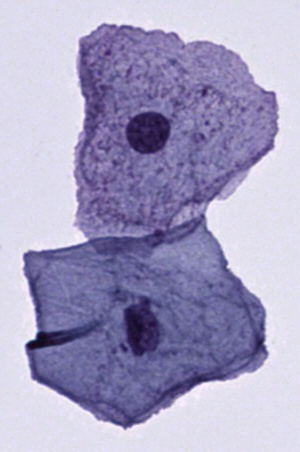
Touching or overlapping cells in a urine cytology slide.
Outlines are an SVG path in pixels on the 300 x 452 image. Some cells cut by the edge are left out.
Superficial squamous epithelial cell at d="M102 24L82 37L78 48V78L81 92L86 99L82 132L74 148L72 172L76 182L78 204L74 222L103 254L146 256L157 246L170 244L203 224L207 203L228 197L238 188L250 168L274 148L278 132V101L275 93L262 89L255 83L244 60L227 48L205 40L186 44L178 34L163 30H141L132 26Z"
Superficial squamous epithelial cell at d="M266 312L262 302L231 271L222 246L201 218L135 238H96L77 246L31 250L24 254V273L38 326V336L26 344L31 378L34 382L66 396L98 419L123 428H131L147 421L196 385L213 380H234L263 366L269 358L264 342Z"
Cells identified: 2 superficial squamous cells.